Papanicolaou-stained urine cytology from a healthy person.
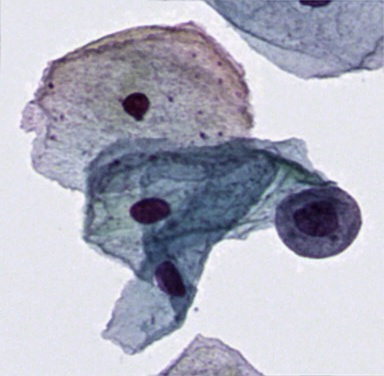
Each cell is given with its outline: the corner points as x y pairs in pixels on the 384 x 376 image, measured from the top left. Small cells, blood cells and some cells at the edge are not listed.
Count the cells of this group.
4 superficial squamous cells and 1 urothelial cell.
- [210 1 211 9 229 21 252 50 299 78 336 78 349 72 379 70 383 66 377 61]: superficial squamous cell
- [246 73 223 45 215 41 200 24 182 22 176 26 128 28 82 45 50 62 43 72 36 92 36 102 44 110 46 124 32 144 32 166 38 174 60 186 88 194 130 188 144 174 159 174 182 182 198 182 226 174 244 162 256 120 250 90 246 84]: superficial squamous cell
- [326 177 313 167 306 143 299 138 274 142 249 136 203 148 170 148 150 140 129 140 105 150 89 168 86 202 82 208 82 239 100 256 130 266 139 278 152 280 168 293 184 299 194 287 214 244 224 238 242 240 257 230 273 227 279 216 298 196 323 184]: superficial squamous cell
- [356 200 332 184 302 190 288 196 277 207 276 231 286 246 299 256 331 258 345 251 360 232 362 213]: urothelial cell
- [218 206 190 199 178 214 148 235 139 250 132 276 102 325 104 338 122 354 135 358 134 355 152 350 170 337 188 317 192 300 207 271 210 252 220 234 222 219]: superficial squamous cell